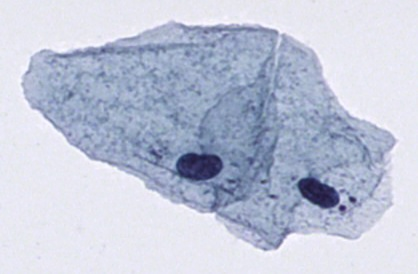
ThinPrep urine specimen, Pap stain; focal planes merged into one sharp picture.
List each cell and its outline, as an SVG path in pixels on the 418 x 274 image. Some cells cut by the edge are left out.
Superficial squamous epithelial cell at d="M33 55L23 79V92L33 107L87 157L135 175L148 188L176 203L189 205L205 213H214L256 194L271 171L279 139V111L273 95L275 55L283 39L274 29L240 23H167L102 47H86L67 53L45 49Z"
Superficial squamous epithelial cell at d="M288 36L282 38L277 53L261 77L219 99L207 113L201 126L203 151L213 163L211 183L217 217L226 230L263 251L279 249L293 233H320L347 239L361 237L393 204L389 154L395 144L394 136L367 121L347 115L325 83L317 55Z"
2 superficial squamous cells.